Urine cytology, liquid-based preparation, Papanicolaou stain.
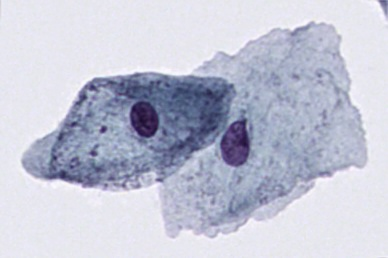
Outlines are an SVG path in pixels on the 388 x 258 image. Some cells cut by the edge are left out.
Superficial squamous epithelial cell at d="M234 92L226 79L206 75L180 77L146 72L93 79L81 88L58 129L29 146L22 157V165L36 179H58L87 189L133 191L155 185L177 172L194 153L214 143L230 118Z"
Superficial squamous epithelial cell at d="M337 30L326 23H308L296 29H274L247 44L238 54H216L196 75L187 77L186 117L174 141L161 154L154 169L164 227L168 236L174 237L182 231H193L203 237H219L235 232L250 219H272L284 207L310 191L315 180L330 177L342 169L362 167L367 163L368 148L358 109L351 103L350 77L340 54V37Z"
In this view: 2 superficial squamous cells.